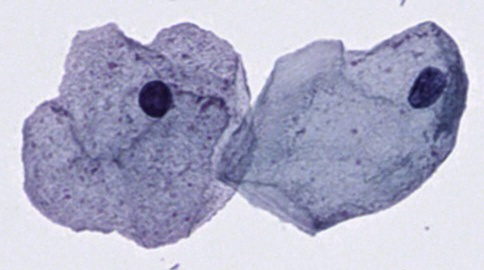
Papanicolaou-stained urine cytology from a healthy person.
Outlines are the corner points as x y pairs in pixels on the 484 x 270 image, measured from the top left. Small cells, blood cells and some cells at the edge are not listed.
Superficial squamous cell at [457 44 438 25 425 21 366 51 346 51 337 40 318 39 304 48 281 56 245 121 226 137 218 149 217 176 236 188 254 206 309 235 316 235 342 221 384 211 399 203 430 179 456 145 470 84]
Superficial squamous cell at [79 31 66 57 64 76 60 81 57 97 38 105 24 121 24 193 43 216 68 229 120 233 144 249 157 249 162 245 176 243 210 221 233 198 250 167 256 137 250 124 250 91 244 64 230 43 194 23 170 25 156 34 151 45 132 40 114 23]
Cells identified: 2 superficial squamous cells.